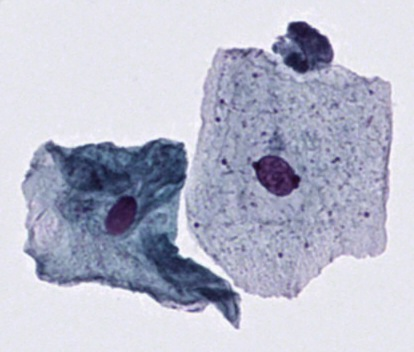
Papanicolaou-stained urine cytology from a healthy person.
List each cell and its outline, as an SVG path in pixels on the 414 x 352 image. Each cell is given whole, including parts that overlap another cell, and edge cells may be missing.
- d="M281 42L272 53L257 48H221L215 52L203 84L202 123L185 194L189 228L201 250L230 277L238 289L264 298H295L335 258H373L382 255L387 244L385 219L389 196V153L393 140L391 84L383 78L359 76L343 66H316L297 46Z": superficial squamous cell
- d="M33 154L29 171L21 186V192L27 201V242L23 249L34 259L35 272L39 279L59 286L93 282L111 288L143 292L152 295L165 307L194 314L213 306L221 311L232 325L239 326L241 299L236 291L215 273L185 258L177 248L179 197L189 164L187 149L182 143L169 138H157L139 148H120L110 142L65 148L46 142Z": superficial squamous cell
Cells identified: 2 superficial squamous cells.